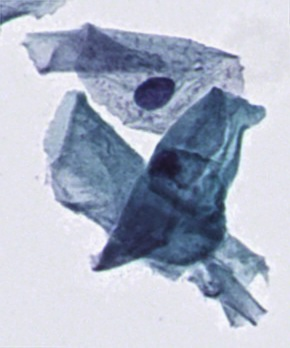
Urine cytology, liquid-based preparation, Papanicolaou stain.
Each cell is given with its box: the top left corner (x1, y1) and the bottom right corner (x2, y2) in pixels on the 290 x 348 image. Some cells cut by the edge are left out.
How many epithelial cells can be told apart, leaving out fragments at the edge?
Cells identified: 2 superficial squamous cells.
Superficial squamous cells: x1=23, y1=24, x2=243, y2=155; x1=91, y1=90, x2=266, y2=277